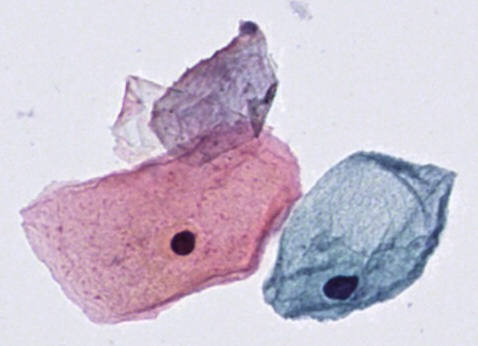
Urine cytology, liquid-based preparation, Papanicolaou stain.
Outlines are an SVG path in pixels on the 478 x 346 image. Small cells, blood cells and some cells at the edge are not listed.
Superficial squamous epithelial cell at d="M287 145L263 125L249 119H238L167 153L139 162L129 169L117 170L85 181H59L49 184L22 209L23 232L31 249L45 263L65 295L93 322L99 325H112L123 321H149L187 295L208 287L243 281L256 273L269 241L278 234L303 195L299 163Z"
Superficial squamous epithelial cell at d="M456 175L448 169L433 165H415L375 151H359L345 157L311 187L294 207L283 226L277 245L276 261L261 289L266 303L285 319L338 321L353 311L389 301L422 276L447 225V203Z"
2 superficial squamous cells.